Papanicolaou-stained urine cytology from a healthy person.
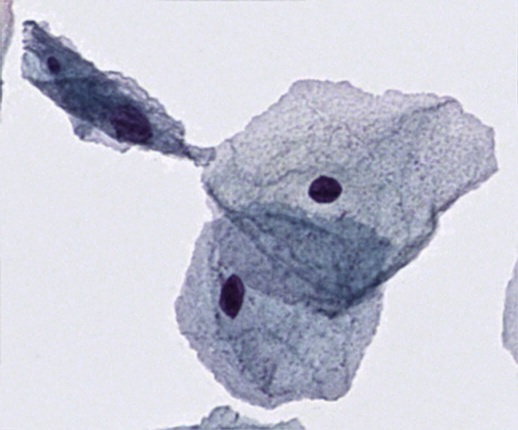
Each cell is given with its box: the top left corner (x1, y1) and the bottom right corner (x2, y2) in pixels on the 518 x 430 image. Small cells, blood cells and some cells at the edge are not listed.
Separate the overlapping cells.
Cells identified: 3 superficial squamous cells.
- x1=21, y1=22, x2=218, y2=168: superficial squamous epithelial cell
- x1=205, y1=79, x2=497, y2=316: superficial squamous epithelial cell
- x1=175, y1=203, x2=398, y2=409: superficial squamous epithelial cell